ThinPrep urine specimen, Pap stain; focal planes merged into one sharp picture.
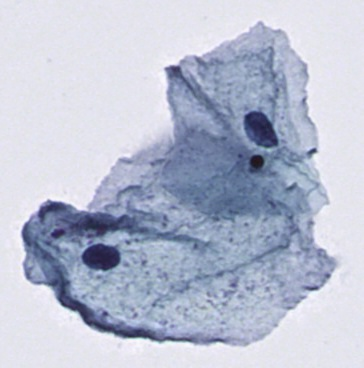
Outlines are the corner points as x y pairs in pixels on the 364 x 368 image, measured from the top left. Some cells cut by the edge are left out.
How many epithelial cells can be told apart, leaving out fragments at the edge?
2 superficial squamous cells.
Superficial squamous cell at [284 31 258 24 206 56 188 56 166 71 166 99 174 136 160 166 160 183 170 198 186 210 216 220 256 220 285 216 302 210 309 198 321 189 312 162 318 148 318 131 308 115 308 69 294 54]
Superficial squamous cell at [26 222 22 236 26 248 24 273 28 280 50 287 59 302 78 313 89 327 122 338 190 342 199 346 217 342 231 346 248 346 266 338 289 310 299 305 310 292 323 287 340 263 336 256 314 244 314 216 327 204 328 195 317 178 310 182 300 182 295 178 297 172 309 169 309 165 278 153 258 150 236 138 204 130 176 134 169 140 157 138 132 158 122 158 97 189 87 212 52 200 43 203]